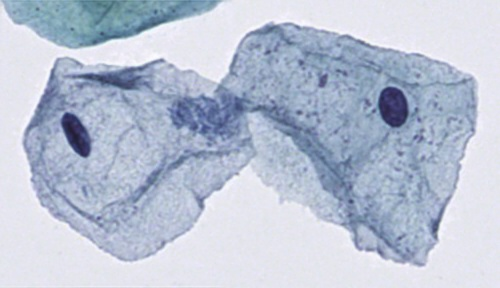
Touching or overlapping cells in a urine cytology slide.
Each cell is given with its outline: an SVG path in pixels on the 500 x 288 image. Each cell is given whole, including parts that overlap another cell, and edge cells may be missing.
1. Superficial squamous cell: d="M243 37L232 58L229 72L216 92V98L223 110L238 120L240 138L250 153V164L262 182L282 200L304 204L325 222L340 224L346 228L358 250L374 252L399 264L424 266L438 240L443 212L454 196L464 150L476 132V80L446 62L431 60L416 52H399L374 46L351 36L297 24L270 22Z"
2. Superficial squamous cell: d="M62 56L54 62L46 90L22 136V145L30 163L32 187L40 204L52 216L104 251L127 262L144 259L157 253L161 247L192 228L203 212L204 200L222 188L251 161L254 145L250 135L248 111L224 86H217L195 72L176 68L164 60L121 68L106 64L86 66L72 56Z"
2 superficial squamous cells.